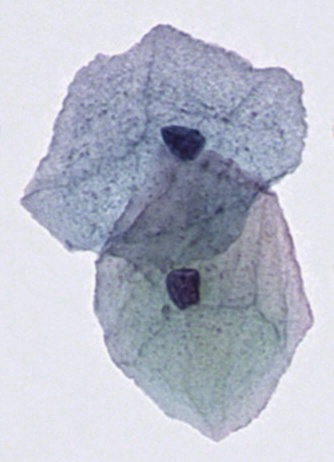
ThinPrep urine specimen, Pap stain; focal planes merged into one sharp picture.
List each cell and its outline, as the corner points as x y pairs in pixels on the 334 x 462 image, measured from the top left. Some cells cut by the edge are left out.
Superficial squamous cell at [153 27 138 44 123 54 99 55 73 77 62 109 55 120 49 149 25 189 21 203 70 251 101 251 128 255 160 269 176 269 219 257 236 239 249 211 262 192 299 167 307 136 307 115 303 107 303 88 293 75 281 67 256 69 239 54 199 41 171 25]
Superficial squamous cell at [203 154 188 161 172 161 164 166 113 231 95 263 93 308 103 327 105 346 113 363 133 379 169 417 186 421 204 436 214 441 222 441 229 433 252 422 265 409 281 376 291 365 296 348 312 327 313 311 305 294 295 247 277 195 241 167 219 156]
Cells identified: 2 superficial squamous cells.